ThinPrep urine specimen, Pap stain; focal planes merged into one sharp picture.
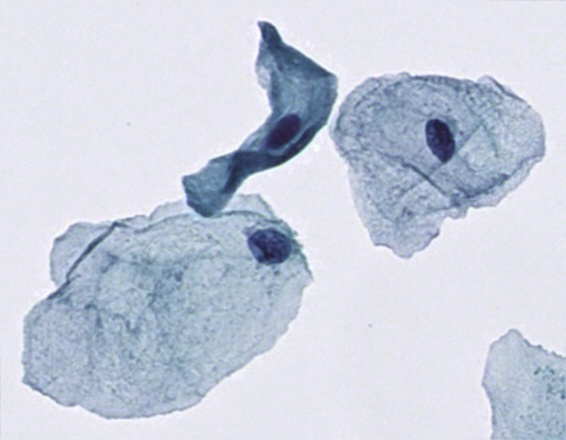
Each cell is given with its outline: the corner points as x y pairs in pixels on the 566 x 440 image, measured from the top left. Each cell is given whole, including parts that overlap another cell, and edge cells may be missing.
1. Superficial squamous epithelial cell: [265 20 259 23 261 48 255 63 258 82 269 97 271 112 264 125 247 139 239 151 215 156 201 170 183 178 185 198 192 209 201 216 217 214 242 181 251 174 279 166 301 152 324 127 337 97 337 78 285 44 274 26]
2. Superficial squamous epithelial cell: [491 76 483 76 478 80 463 80 435 74 415 76 399 72 367 78 345 96 331 122 329 132 349 170 353 202 373 243 391 249 402 258 409 258 436 238 445 218 460 219 471 206 490 208 513 192 532 167 544 158 545 130 541 116]
3. Superficial squamous epithelial cell: [295 230 278 219 266 201 257 194 239 194 225 209 211 214 200 214 184 202 171 202 157 206 149 216 138 214 95 225 94 238 66 272 58 288 30 309 25 316 21 356 24 384 62 406 83 406 95 415 105 418 148 418 195 406 223 378 255 356 272 349 296 317 301 307 301 296 313 276]
3 superficial squamous cells.